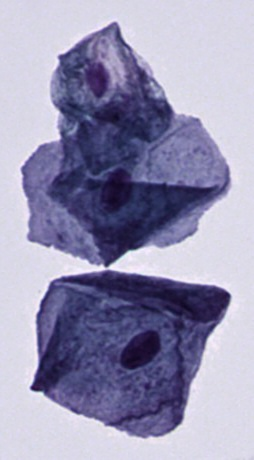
Urine cytology, liquid-based preparation, Papanicolaou stain.
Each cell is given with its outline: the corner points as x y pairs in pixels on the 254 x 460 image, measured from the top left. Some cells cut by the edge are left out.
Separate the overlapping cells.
3 superficial squamous cells.
- [117 24 109 24 93 40 65 49 58 55 59 65 50 79 49 93 59 111 57 131 65 158 57 181 57 188 60 190 116 192 141 160 145 146 163 135 172 123 172 110 161 86 150 71 148 61 126 44]: superficial squamous epithelial cell
- [195 116 196 119 175 115 163 100 138 98 126 90 119 90 101 108 82 118 74 133 40 144 22 169 29 207 28 241 42 247 61 249 71 257 105 267 129 250 142 245 171 247 189 240 197 232 202 216 225 196 230 187 228 165 207 128]: superficial squamous epithelial cell
- [53 280 44 294 35 322 39 364 33 378 33 389 47 394 53 402 79 416 101 420 138 438 164 436 178 427 185 414 193 379 203 360 207 338 226 316 231 303 230 294 218 286 184 284 157 276 123 274 114 270 63 276]: superficial squamous epithelial cell